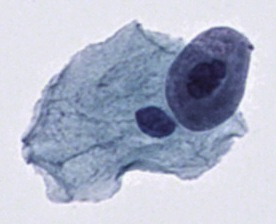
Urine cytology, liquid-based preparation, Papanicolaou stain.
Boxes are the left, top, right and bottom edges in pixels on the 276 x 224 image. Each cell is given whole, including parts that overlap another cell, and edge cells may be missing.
- left=166, top=26, right=252, bottom=130: superficial squamous epithelial cell
- left=22, top=22, right=248, bottom=204: superficial squamous epithelial cell
In this view: 2 superficial squamous cells.